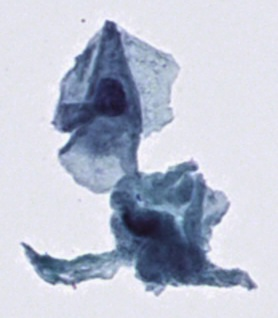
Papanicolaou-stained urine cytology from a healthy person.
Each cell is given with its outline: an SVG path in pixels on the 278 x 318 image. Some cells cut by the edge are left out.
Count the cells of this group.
Cells identified: 2 superficial squamous cells.
Superficial squamous cell at d="M111 21L105 23L89 41L64 77L53 124L58 130L71 134L70 141L59 151L61 164L76 182L101 195L124 181H131L139 176L137 155L141 136L156 132L172 120L171 88L179 73V66L171 55L129 35Z"
Superficial squamous cell at d="M256 290L255 283L246 272L240 269H216L206 260L211 252L209 244L214 225L220 223L229 211V197L204 182L199 172L198 159L173 164L163 173L144 170L120 177L113 186L110 219L117 237L116 248L100 253H87L78 258L56 259L49 255H40L32 246L20 241L27 251L30 263L50 285H77L88 281L110 282L122 267L133 264L135 275L145 284L147 292L156 297H162L171 287L179 286L206 289L237 286L247 293Z"